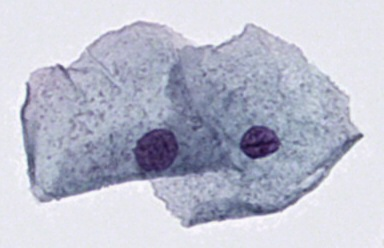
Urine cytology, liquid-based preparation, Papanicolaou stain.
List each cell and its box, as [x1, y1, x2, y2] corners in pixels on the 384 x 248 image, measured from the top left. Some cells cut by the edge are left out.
Superficial squamous epithelial cell at [20, 20, 230, 202]
Superficial squamous epithelial cell at [152, 24, 362, 227]
Cells identified: 2 superficial squamous cells.